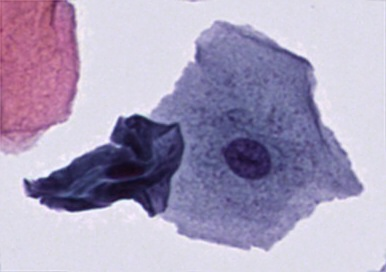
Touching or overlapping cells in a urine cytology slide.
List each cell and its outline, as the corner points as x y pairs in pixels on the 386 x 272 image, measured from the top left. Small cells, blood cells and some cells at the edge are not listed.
Superficial squamous epithelial cell at [216 22 197 38 195 62 183 70 172 93 157 104 152 113 153 122 163 132 156 145 157 170 167 183 163 216 174 223 183 236 236 248 269 250 321 202 357 196 362 193 363 186 352 171 345 150 335 134 323 125 313 99 316 87 315 72 309 62 284 50 251 26]
Superficial squamous epithelial cell at [185 139 181 128 174 122 161 122 137 114 119 118 109 142 87 152 65 168 59 168 42 178 25 180 21 189 29 198 54 210 99 210 115 202 135 200 149 215 158 218 167 208 171 180 179 170 184 156]
In this view: 2 superficial squamous cells.